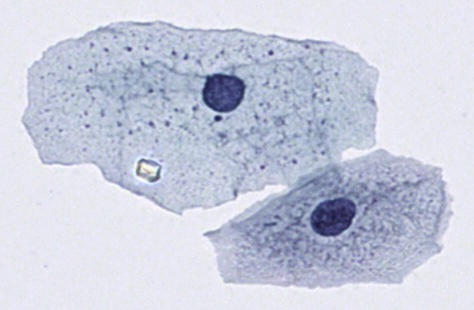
ThinPrep urine specimen, Pap stain; focal planes merged into one sharp picture.
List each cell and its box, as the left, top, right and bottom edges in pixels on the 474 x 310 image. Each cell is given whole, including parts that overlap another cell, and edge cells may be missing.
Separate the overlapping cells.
In this view: 2 superficial squamous cells.
Superficial squamous cells: left=21, top=25, right=377, bottom=215; left=207, top=149, right=451, bottom=287